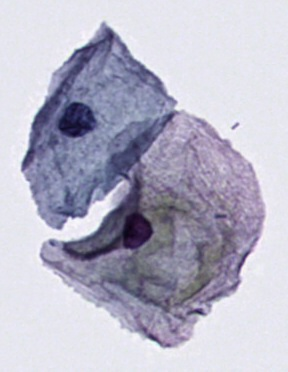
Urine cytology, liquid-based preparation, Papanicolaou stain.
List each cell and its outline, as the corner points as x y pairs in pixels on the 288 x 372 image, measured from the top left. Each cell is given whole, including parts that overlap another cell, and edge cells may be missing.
- [108 24 102 25 94 38 77 49 66 64 51 76 48 97 34 118 28 152 22 160 22 172 29 182 34 204 47 225 55 230 60 230 68 218 79 218 87 213 92 202 105 196 120 179 128 176 144 152 163 132 176 110 173 98 161 80 128 52 126 44]: superficial squamous epithelial cell
- [181 110 160 120 133 124 120 134 110 159 110 170 124 178 115 190 113 208 104 216 97 231 70 242 46 240 40 248 42 262 70 288 108 311 126 329 166 348 178 348 187 343 194 334 195 324 210 313 212 305 239 288 242 282 242 265 262 236 266 216 258 178 252 164 206 120]: superficial squamous epithelial cell
2 superficial squamous cells.